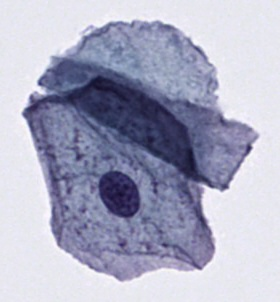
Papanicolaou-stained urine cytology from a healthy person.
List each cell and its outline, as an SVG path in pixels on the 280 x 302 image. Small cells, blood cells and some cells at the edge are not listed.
Superficial squamous cell at d="M51 59L38 81L46 98L74 111L80 119L100 128L116 140L143 148L176 168L189 180L210 188L227 190L235 171L258 138L251 127L222 116L216 99L218 80L213 64L200 47L181 30L162 21H113L100 27H89L71 50Z"
Superficial squamous cell at d="M32 94L24 107V118L30 125L34 147L44 171L50 195V227L60 248L96 272L108 273L120 281H132L156 269L197 271L210 263L214 257L216 243L202 209L204 188L196 173L192 141L186 127L166 107L112 77L94 78L71 93Z"
2 superficial squamous cells.